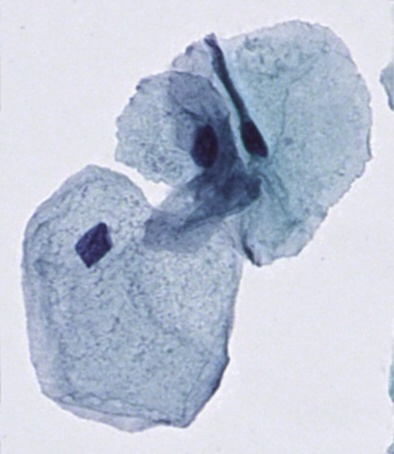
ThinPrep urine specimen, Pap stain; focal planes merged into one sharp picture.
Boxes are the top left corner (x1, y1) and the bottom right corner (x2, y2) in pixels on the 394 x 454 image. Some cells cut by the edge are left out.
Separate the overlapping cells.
Cells identified: 3 superficial squamous cells.
- x1=115, y1=60, x2=259, y2=220: superficial squamous epithelial cell
- x1=116, y1=21, x2=371, y2=265: superficial squamous epithelial cell
- x1=23, y1=165, x2=255, y2=433: superficial squamous epithelial cell